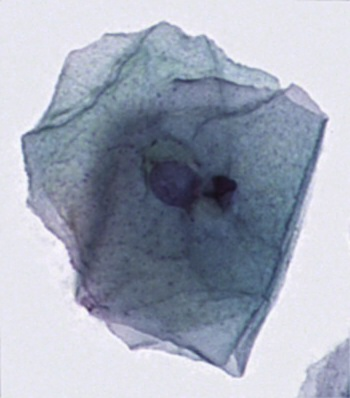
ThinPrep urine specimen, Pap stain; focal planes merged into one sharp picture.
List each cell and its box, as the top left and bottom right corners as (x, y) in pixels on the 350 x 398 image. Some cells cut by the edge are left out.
Superficial squamous cells: (21, 20), (326, 376); (76, 79), (331, 364)
Cells identified: 2 superficial squamous cells.